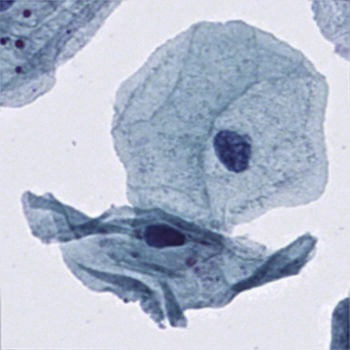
Urine cytology, liquid-based preparation, Papanicolaou stain.
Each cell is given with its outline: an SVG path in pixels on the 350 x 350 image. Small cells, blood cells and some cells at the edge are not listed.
- d="M305 52L240 19L223 22L201 18L184 32L160 43L144 65L122 82L113 109L112 139L115 152L128 173L130 199L137 211L134 231L139 242L153 246L225 243L237 228L257 222L287 205L319 199L324 195L331 182L325 131L328 78L314 66Z": superficial squamous cell
- d="M22 197L23 214L29 230L45 245L62 243L64 263L74 281L95 293L114 295L123 303L137 304L155 327L162 331L186 330L189 327L188 311L217 310L228 306L244 293L286 284L305 268L317 248V238L312 230L300 234L285 247L276 250L252 235H221L154 207L114 205L98 216L89 217L48 193L36 195L26 191Z": superficial squamous cell
In this view: 2 superficial squamous cells.